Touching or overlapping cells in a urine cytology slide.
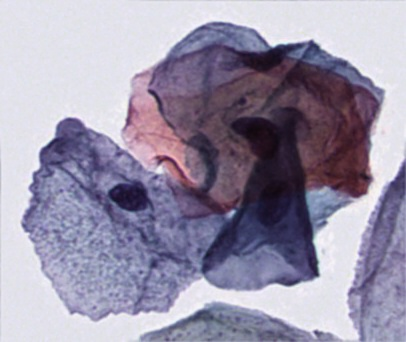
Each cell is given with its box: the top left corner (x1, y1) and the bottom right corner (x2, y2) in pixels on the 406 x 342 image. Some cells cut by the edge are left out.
Superficial squamous cell at x1=125, y1=48, x2=381, y2=225
Superficial squamous cell at x1=148, y1=23, x2=384, y2=272
Superficial squamous cell at x1=21, y1=121, x2=231, y2=321
Superficial squamous cell at x1=203, y1=119, x2=320, y2=291
In this view: 4 superficial squamous cells.